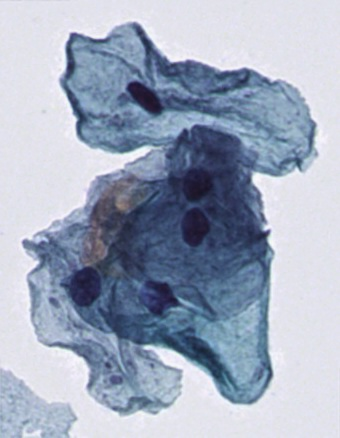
Papanicolaou-stained urine cytology from a healthy person.
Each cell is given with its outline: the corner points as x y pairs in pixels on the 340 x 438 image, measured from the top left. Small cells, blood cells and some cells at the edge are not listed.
- [68 37 66 68 60 77 60 85 76 113 77 136 94 149 110 153 128 153 136 149 160 147 166 151 170 173 174 177 189 166 211 173 246 171 283 177 293 171 309 170 318 157 318 128 305 99 298 89 282 79 266 78 253 69 222 71 196 61 168 61 157 50 139 23 123 23 111 30 104 39 92 39 80 33]: superficial squamous cell
- [84 185 81 199 85 205 88 225 95 239 126 271 152 279 170 279 187 284 221 321 231 321 242 315 260 297 272 269 271 248 263 222 261 193 256 178 247 164 232 155 226 147 218 146 200 136 184 134 159 144 142 158 90 179]: superficial squamous cell
- [177 130 158 186 130 224 105 251 96 255 84 268 75 271 60 288 85 322 97 332 118 337 135 349 170 345 182 350 203 367 225 397 260 400 268 391 272 379 269 351 270 227 267 206 256 179 254 148 237 136 216 130]: superficial squamous cell
- [85 204 57 224 24 240 25 245 32 248 36 262 35 269 28 276 37 340 45 345 71 350 82 355 89 362 92 391 97 400 110 412 118 415 162 414 170 402 174 407 180 403 184 393 184 377 182 371 168 367 156 356 149 336 154 311 154 294 139 255 119 235 110 213 98 206]: superficial squamous cell
4 superficial squamous cells.